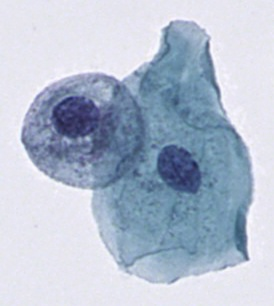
Urine cytology, liquid-based preparation, Papanicolaou stain.
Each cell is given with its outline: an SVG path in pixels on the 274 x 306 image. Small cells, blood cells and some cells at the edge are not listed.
- d="M79 73L58 80L37 95L23 121L21 141L31 161L53 180L81 189H100L113 184L136 165L145 149L147 121L136 96L125 83L105 73Z": superficial squamous epithelial cell
- d="M191 21H174L165 26L161 35V47L154 59L118 85L100 125L95 146L91 209L99 225L101 239L122 270L152 283H174L183 277L227 269L245 263L249 258L247 211L253 200L251 156L223 110L209 53V37L202 28Z": superficial squamous epithelial cell
2 superficial squamous cells.